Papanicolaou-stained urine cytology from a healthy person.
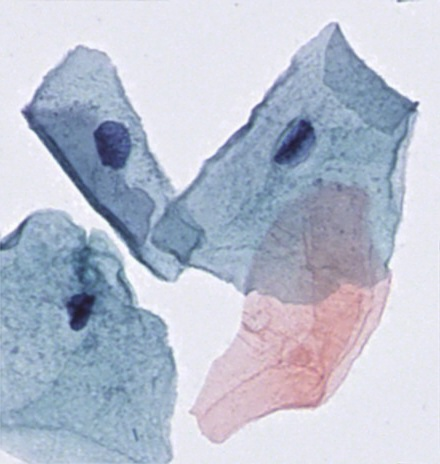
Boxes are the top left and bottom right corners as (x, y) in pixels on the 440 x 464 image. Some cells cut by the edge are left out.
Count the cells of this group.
Cells identified: 3 superficial squamous cells.
Superficial squamous cell at (22, 46), (202, 282)
Superficial squamous cell at (150, 22), (418, 305)
Superficial squamous cell at (192, 180), (392, 444)